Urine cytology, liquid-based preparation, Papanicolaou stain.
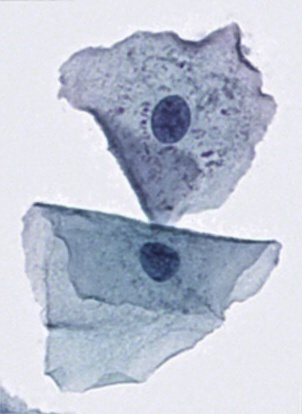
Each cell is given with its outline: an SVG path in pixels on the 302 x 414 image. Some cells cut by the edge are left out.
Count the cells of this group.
2 superficial squamous cells.
1. Superficial squamous epithelial cell: d="M237 23L221 27L200 41L181 39L177 33L171 31H137L107 49L87 47L77 51L59 69V95L71 107L93 115L106 135L110 152L129 179L141 203V209L155 223L167 225L175 223L185 213L209 211L220 207L255 158V147L277 110L273 97L265 95L261 90V74L247 59V53L241 45V29Z"
2. Superficial squamous epithelial cell: d="M43 371L66 393H84L105 385L147 381L157 367L175 355L191 349L204 336L221 326L231 304L249 298L263 287L279 263L281 243L223 237L161 223H146L112 213L47 203L33 204L27 209L23 219L21 240L25 249V271L35 298L43 307L41 321L49 331Z"